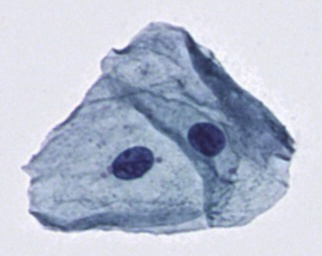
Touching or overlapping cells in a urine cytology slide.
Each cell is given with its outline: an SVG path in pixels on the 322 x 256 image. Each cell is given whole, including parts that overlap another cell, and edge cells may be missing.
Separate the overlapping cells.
2 superficial squamous cells.
1. Superficial squamous cell: d="M145 26L127 48L113 50L104 56L101 62L103 76L98 79L96 87L115 102L144 117L163 140L183 154L200 177L201 205L207 226L238 228L249 224L261 212L276 205L289 190V163L297 148L293 136L258 99L237 86L227 76L214 53L194 41L185 28L163 22Z"
2. Superficial squamous cell: d="M23 169L31 180L27 193L29 212L36 221L53 232H195L214 226L215 210L225 192L223 182L211 174L205 154L191 140V128L195 124L193 110L181 102L139 91L117 76H101L90 87L74 113L47 135L38 153Z"